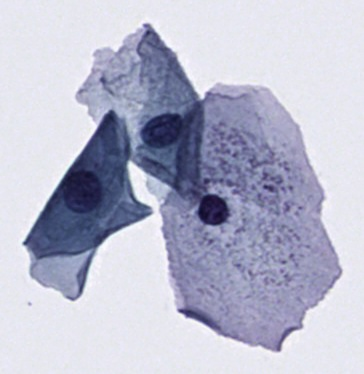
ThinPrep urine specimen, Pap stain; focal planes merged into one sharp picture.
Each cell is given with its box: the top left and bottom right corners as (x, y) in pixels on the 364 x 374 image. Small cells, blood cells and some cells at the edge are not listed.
1. Superficial squamous epithelial cell: (75, 25), (204, 194)
2. Superficial squamous epithelial cell: (24, 113), (152, 301)
3. Superficial squamous epithelial cell: (160, 83), (342, 351)
3 superficial squamous cells.